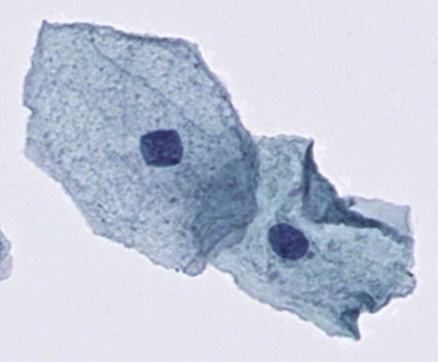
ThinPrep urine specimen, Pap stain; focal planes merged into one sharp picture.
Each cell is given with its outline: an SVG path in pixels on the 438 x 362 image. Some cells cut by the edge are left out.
1. Superficial squamous epithelial cell: d="M45 22L41 25L31 67L23 84V104L31 112L27 121L24 155L49 177L59 181L67 195L75 201L93 233L134 249L159 266L182 271L187 275L203 273L219 249L236 243L243 236L259 209L257 143L237 115L229 91L205 65L196 46L187 39L134 35L113 27L82 21Z"
2. Superficial squamous epithelial cell: d="M260 137L237 159L221 169L201 190L191 221V233L197 247L213 267L232 276L241 290L261 303L279 311H289L333 337L358 339V316L380 311L391 300L411 295L417 287L413 271L415 239L411 230L409 208L365 197L340 198L315 165L312 140L299 135Z"
In this view: 2 superficial squamous cells.